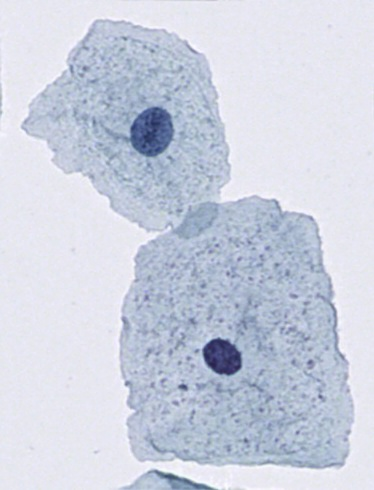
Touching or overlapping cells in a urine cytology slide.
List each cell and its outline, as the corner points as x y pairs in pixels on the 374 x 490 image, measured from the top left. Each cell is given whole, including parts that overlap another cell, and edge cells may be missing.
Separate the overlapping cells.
2 superficial squamous cells.
Superficial squamous epithelial cell at [99 19 91 25 89 33 69 53 67 71 34 99 23 129 48 144 59 168 67 173 87 175 113 209 123 217 153 233 172 231 191 239 212 224 219 197 231 175 229 149 219 117 217 92 211 80 210 67 202 54 169 31 137 27 125 21]
Superficial squamous epithelial cell at [314 218 304 213 284 211 275 199 255 195 226 203 200 203 191 209 172 231 155 237 139 248 135 256 135 278 121 308 119 363 121 375 129 391 127 405 131 410 127 421 129 445 139 460 145 463 185 461 199 465 285 465 315 469 340 467 349 455 349 434 355 415 349 391 349 365 337 345 337 312 333 303 333 281 323 264 321 237]